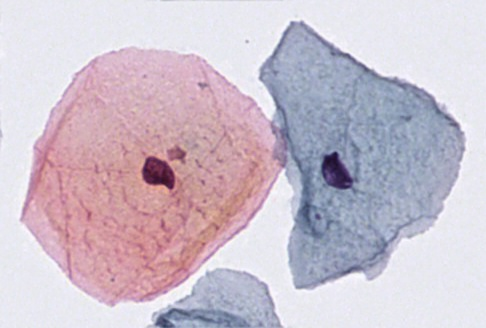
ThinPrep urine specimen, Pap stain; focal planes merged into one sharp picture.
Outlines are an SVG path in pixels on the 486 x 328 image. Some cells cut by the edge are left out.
- d="M297 20L287 27L274 52L259 69V78L275 101V153L295 192L291 202L295 226L287 246L293 282L299 290H311L354 272L373 280L385 270L391 254L403 238L423 233L441 214L445 198L459 174L465 150L464 132L457 120L429 93L401 78L379 75L323 39L305 22Z": superficial squamous cell
- d="M199 55L177 54L167 50L123 48L93 58L76 73L50 112L44 132L33 148L31 178L21 212V222L79 290L107 306H116L121 302H147L181 286L222 245L248 226L265 204L269 192L284 170L287 143L280 129L263 113L258 103L243 94Z": superficial squamous cell
Cells identified: 2 superficial squamous cells.